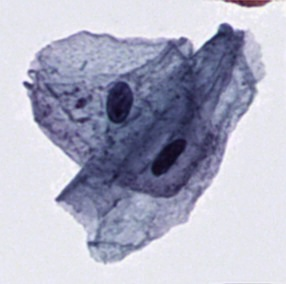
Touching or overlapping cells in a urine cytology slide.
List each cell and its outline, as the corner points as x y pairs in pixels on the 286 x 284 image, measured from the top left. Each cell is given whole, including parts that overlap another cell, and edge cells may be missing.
1. Superficial squamous epithelial cell: [41 48 25 76 31 112 45 135 84 167 95 168 118 180 141 176 175 140 193 132 203 119 203 97 192 64 195 50 193 43 187 38 119 38 111 34 94 34 83 30]
2. Superficial squamous epithelial cell: [249 32 238 32 225 24 215 37 179 66 165 72 152 72 139 77 137 85 141 101 122 141 110 150 103 150 86 161 83 170 56 198 55 202 84 227 87 234 87 250 94 260 103 264 115 264 161 238 173 226 179 226 188 220 195 202 219 172 229 136 243 114 255 102 257 83 265 76 261 49]
Cells identified: 2 superficial squamous cells.